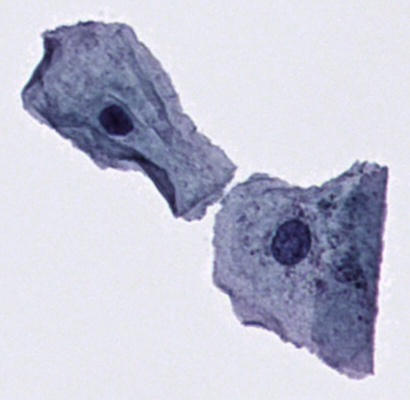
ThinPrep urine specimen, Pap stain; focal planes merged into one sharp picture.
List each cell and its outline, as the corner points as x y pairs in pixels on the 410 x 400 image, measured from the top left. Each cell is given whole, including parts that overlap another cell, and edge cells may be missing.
Superficial squamous epithelial cell at [42 33 45 48 43 59 21 95 23 106 29 114 57 130 75 148 89 154 99 168 125 172 139 170 145 173 166 197 172 212 179 220 201 220 208 205 222 198 235 174 235 166 225 152 198 131 193 120 186 115 170 78 149 48 140 42 133 28 121 22 79 22 72 26 50 28]
Superficial squamous epithelial cell at [255 172 227 194 213 220 211 277 214 284 231 298 233 312 242 325 267 328 276 333 283 342 312 352 334 371 349 379 366 379 373 374 375 368 375 324 379 311 377 296 383 258 383 232 387 219 389 172 383 164 359 162 323 186 308 188 291 186 280 178]
2 superficial squamous cells.